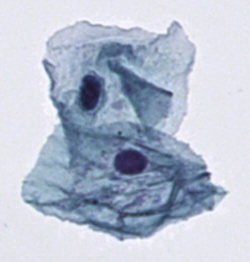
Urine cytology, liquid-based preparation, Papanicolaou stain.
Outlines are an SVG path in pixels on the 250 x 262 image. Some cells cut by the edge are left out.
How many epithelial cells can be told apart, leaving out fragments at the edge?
Cells identified: 2 superficial squamous cells.
1. Superficial squamous epithelial cell: d="M177 22L163 37L141 28L124 30L81 21L59 30L49 39L44 48L42 65L50 78L51 99L58 107V115L66 131L73 167L88 164L106 167L114 152L126 146L131 138L147 137L153 144L171 136L182 124L189 112L188 78L194 64L195 48Z"
2. Superficial squamous epithelial cell: d="M21 187V194L26 202L42 214L75 225H85L118 239H144L153 236L172 223H179L215 209L227 193L225 188L212 181L207 165L189 145L135 123H117L97 129L61 126L45 141L35 167L25 177Z"